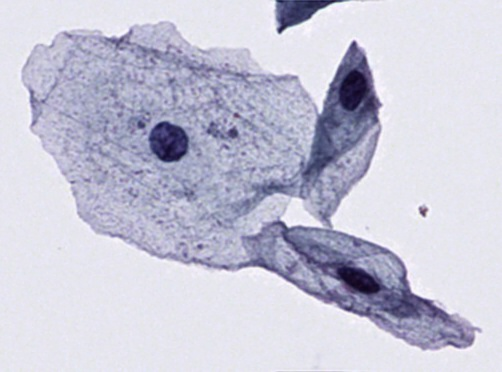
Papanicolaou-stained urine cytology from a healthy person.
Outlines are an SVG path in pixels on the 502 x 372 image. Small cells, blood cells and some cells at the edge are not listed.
1. Superficial squamous epithelial cell: d="M36 46L21 74V80L31 95L32 133L57 160L59 169L71 184L77 211L97 234L120 238L158 258L214 270H240L257 263L269 240L282 226L290 200L303 198L333 159V148L324 134L318 110L301 80L293 74H271L265 71L250 52L243 48L199 50L185 41L179 30L169 22L139 24L119 38L105 36L97 30H69L54 37L50 44Z"
2. Superficial squamous epithelial cell: d="M359 44H351L335 72V78L327 89L313 136L311 160L305 173L301 201L310 215L322 224H329L341 200L367 172L381 132V102L375 90L367 56Z"
3. Superficial squamous epithelial cell: d="M242 239L245 253L254 263L282 274L303 291L318 298L334 302L347 310L370 315L395 335L402 333L416 346L437 348L451 344L465 350L473 345L474 322L467 317L441 310L435 303L412 292L408 287V278L402 262L377 245L348 235L332 234L304 226L292 229L282 222H264L259 233L247 235Z"
In this view: 3 superficial squamous cells.